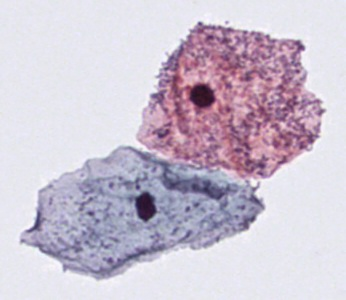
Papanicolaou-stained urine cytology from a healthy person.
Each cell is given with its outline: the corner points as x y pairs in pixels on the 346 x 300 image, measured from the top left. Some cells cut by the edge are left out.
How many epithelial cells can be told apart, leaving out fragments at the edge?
2 superficial squamous cells.
- [201 22 192 28 187 38 163 64 157 89 143 114 137 140 174 166 207 172 225 172 238 180 264 180 283 164 310 150 321 132 323 104 306 89 307 74 301 66 305 45 301 40 294 38 277 40 263 32]: superficial squamous cell
- [19 239 23 244 38 248 56 258 73 274 85 274 98 280 106 280 128 271 135 264 149 262 171 250 203 250 225 238 243 233 264 210 265 202 258 197 249 182 221 172 201 174 189 166 167 162 134 146 122 146 106 158 87 160 76 171 66 173 43 188 37 196 37 222 32 228 25 230]: superficial squamous cell